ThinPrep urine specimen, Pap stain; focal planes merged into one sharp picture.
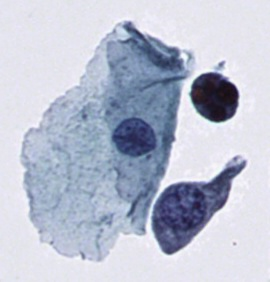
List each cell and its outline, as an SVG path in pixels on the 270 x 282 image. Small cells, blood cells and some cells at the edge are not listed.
Superficial squamous epithelial cell at d="M130 21L116 24L101 41L79 85L50 104L40 124L36 128L29 129L24 136L19 155L25 169L23 187L29 199V217L41 239L62 255L79 257L94 263L106 258L122 234L143 235L147 230L149 209L169 164L177 128V110L183 91V79L191 73V67L185 63L177 47H171L145 34Z"
Superficial squamous epithelial cell at d="M246 158L237 157L232 160L220 176L209 183L182 181L171 183L163 189L151 211V229L165 254L175 255L188 246L225 205L233 177L244 167Z"
In this view: 2 superficial squamous cells.